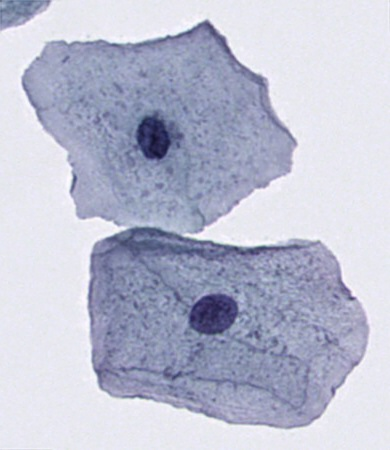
ThinPrep urine specimen, Pap stain; focal planes merged into one sharp picture.
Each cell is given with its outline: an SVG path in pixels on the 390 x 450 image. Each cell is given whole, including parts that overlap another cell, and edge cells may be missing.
Superficial squamous cell at d="M214 24L203 21L189 31L175 36L123 45L107 41H49L38 58L28 66L21 83L44 129L67 151L73 171L71 195L80 219L99 217L126 229H150L172 235H189L209 226L251 192L269 185L273 179L282 177L292 169L297 142L274 113L269 101V85L266 79L243 67L233 57L228 43Z"
Superficial squamous cell at d="M93 245L87 293L93 369L100 387L113 397L153 399L229 423L296 429L306 426L322 415L347 375L356 368L366 352L369 325L365 310L343 284L337 259L321 242L291 239L279 245L235 247L195 237H184L171 231L136 227L103 238Z"
2 superficial squamous cells.